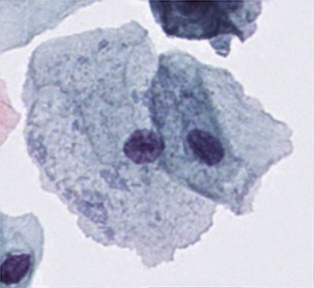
ThinPrep urine specimen, Pap stain; focal planes merged into one sharp picture.
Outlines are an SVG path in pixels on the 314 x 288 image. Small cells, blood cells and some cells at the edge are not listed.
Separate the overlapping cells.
In this view: 2 superficial squamous cells.
- d="M168 50L159 56L157 70L145 93V104L159 147V165L168 177L191 192L215 204H221L237 215L245 216L253 209L261 176L272 165L293 152L291 129L281 120L269 116L259 100L246 95L243 86L225 69L197 62L187 52Z": superficial squamous cell
- d="M39 44L25 75L23 93L28 109L24 138L40 185L73 210L79 227L86 235L97 242L134 251L145 266L172 261L176 249L198 244L212 228L214 211L223 196V185L230 183L241 169V159L230 146L218 108L198 70L183 62L161 57L155 50L146 26L138 21L124 26L70 34Z": superficial squamous cell